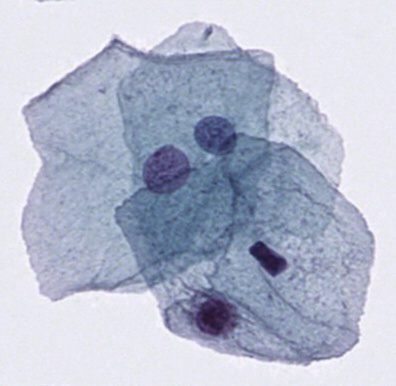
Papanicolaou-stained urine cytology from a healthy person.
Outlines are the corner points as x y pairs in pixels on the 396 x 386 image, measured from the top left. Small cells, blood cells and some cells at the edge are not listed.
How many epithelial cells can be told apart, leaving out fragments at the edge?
In this view: 3 superficial squamous cells.
- [271 54 259 49 244 51 238 48 221 28 208 23 193 23 186 26 152 53 142 53 124 41 114 39 104 51 60 79 24 107 24 118 35 149 42 159 42 166 24 207 22 236 43 296 59 301 68 295 84 291 142 293 147 289 154 289 202 259 217 257 236 241 254 214 258 201 257 182 272 151 266 122 278 73]: superficial squamous cell
- [342 124 299 84 240 48 159 52 138 60 131 66 125 79 121 104 126 143 133 158 131 196 142 230 158 247 175 251 203 250 238 239 274 232 310 235 310 240 325 235 336 218 341 202 347 161]: superficial squamous cell
- [119 209 118 223 139 259 158 303 161 317 169 330 178 337 192 339 203 347 225 355 286 365 309 365 314 361 339 357 349 352 360 341 360 319 370 284 376 241 359 210 326 181 313 163 298 152 274 143 241 138 221 157 202 159 187 169 173 173 151 171]: superficial squamous cell